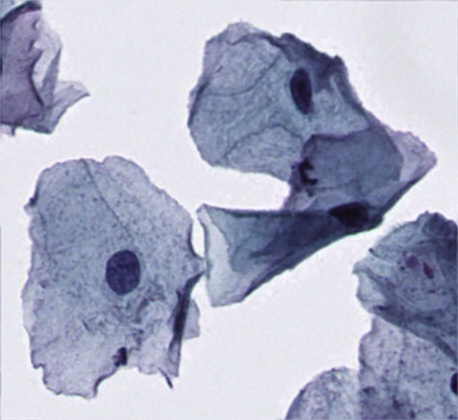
ThinPrep urine specimen, Pap stain; focal planes merged into one sharp picture.
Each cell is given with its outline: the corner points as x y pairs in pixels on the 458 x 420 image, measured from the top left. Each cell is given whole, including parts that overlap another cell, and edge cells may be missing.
- [206 43 202 75 189 94 187 128 206 163 247 174 267 174 288 181 293 189 306 194 339 190 351 196 365 196 400 180 403 158 397 146 395 132 363 108 349 82 345 63 339 57 319 52 292 34 270 34 247 22 236 22]: superficial squamous epithelial cell
- [439 158 417 135 398 130 379 129 351 135 311 137 305 140 293 155 289 173 289 195 283 209 246 211 218 204 199 208 197 219 216 306 223 309 243 302 270 280 304 263 340 239 377 232 395 207 437 168]: superficial squamous epithelial cell
- [120 156 108 156 104 160 66 160 45 168 37 180 34 196 25 206 30 216 31 265 29 278 23 286 21 296 23 323 31 341 31 364 41 370 46 388 62 396 79 396 92 400 96 397 102 381 123 366 135 366 145 374 161 374 172 384 177 380 184 342 194 339 199 333 199 310 193 292 207 271 207 266 193 246 192 216 165 190 157 188 140 166]: superficial squamous epithelial cell
In this view: 3 superficial squamous cells.